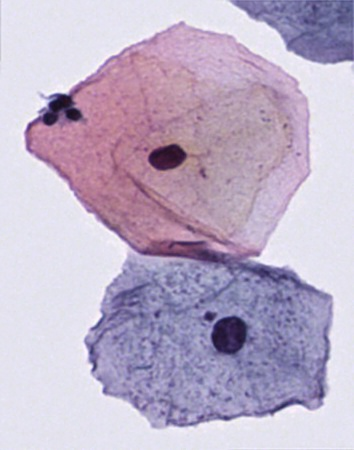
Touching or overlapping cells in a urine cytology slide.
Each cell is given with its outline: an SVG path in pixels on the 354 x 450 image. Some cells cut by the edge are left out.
1. Superficial squamous cell: d="M28 125L25 131L27 151L61 177L89 213L145 257L224 259L229 263H242L259 256L295 191L311 173L309 103L301 93L299 83L288 73L226 33L201 31L183 22L111 56L91 77L79 81L64 95L59 106L42 110Z"
2. Superficial squamous cell: d="M85 336L91 373L102 385L106 395L126 400L157 429L192 427L207 421H228L245 415L266 417L287 405H303L311 411H317L323 407L329 393L327 364L331 355L329 331L333 325V299L328 293L307 285L292 269L271 267L265 263L243 259L202 241H161L150 249L130 253L121 273L103 293V316Z"
2 superficial squamous cells.